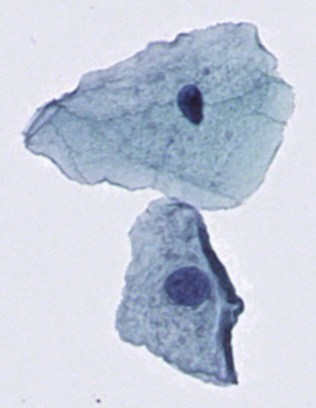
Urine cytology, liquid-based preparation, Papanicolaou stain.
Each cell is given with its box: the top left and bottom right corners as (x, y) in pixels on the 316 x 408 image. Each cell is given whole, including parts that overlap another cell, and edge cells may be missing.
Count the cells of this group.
2 superficial squamous cells.
Superficial squamous cells: (24, 22), (294, 210); (116, 198), (244, 386)